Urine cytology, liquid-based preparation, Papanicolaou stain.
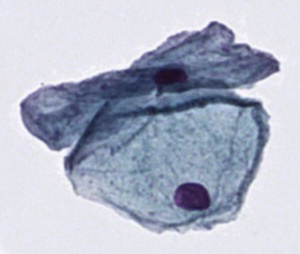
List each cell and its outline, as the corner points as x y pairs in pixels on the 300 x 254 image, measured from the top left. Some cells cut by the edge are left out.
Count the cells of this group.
3 superficial squamous cells.
Superficial squamous cell at [282 63 278 56 244 40 233 25 216 20 178 35 153 53 117 69 107 77 104 88 113 97 127 103 179 112 225 93 261 86 280 71]
Superficial squamous cell at [187 68 184 64 143 69 119 68 73 83 44 87 27 95 21 101 19 120 44 149 78 150 106 132 127 130 154 116 174 115 182 110 189 101 186 93]
Superficial squamous cell at [266 109 257 99 242 97 234 91 207 89 160 95 150 103 116 101 101 112 75 148 66 155 66 177 80 197 108 205 115 212 155 233 211 231 237 216 244 205 249 187 259 172 264 148 270 137 270 119]